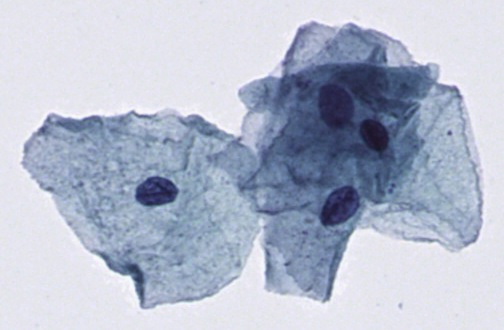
Papanicolaou-stained urine cytology from a healthy person.
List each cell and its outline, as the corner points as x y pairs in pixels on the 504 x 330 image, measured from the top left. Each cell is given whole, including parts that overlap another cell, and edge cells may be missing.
1. Superficial squamous cell: [239 90 239 99 246 107 276 116 266 145 266 154 275 165 300 174 321 189 361 194 463 250 478 236 483 223 484 187 480 143 474 120 463 96 436 83 426 65 403 44 374 28 347 25 310 61 291 71 263 79]
2. Superficial squamous cell: [300 28 290 38 288 55 281 71 276 133 285 145 301 157 305 175 320 202 332 214 347 223 370 227 389 236 458 251 450 229 444 190 430 159 426 130 418 104 416 60 411 48 396 37 371 32 356 25 311 22]
3. Superficial squamous cell: [442 67 427 63 404 68 392 62 374 62 292 72 233 141 214 153 214 159 234 188 248 202 269 211 302 206 331 228 351 230 367 219 394 188 399 147 395 134 397 136 427 104 437 87]
4. Superficial squamous cell: [383 44 355 71 340 70 299 79 292 89 283 124 275 137 254 156 243 171 243 196 260 213 263 221 263 273 267 289 275 298 333 302 334 281 352 238 371 208 401 181 409 164 422 151 428 139 424 111 419 105 408 104 401 99 400 89]
5. Superficial squamous cell: [50 115 26 141 22 167 39 186 51 194 64 221 86 249 104 260 116 273 133 278 138 301 143 308 152 309 166 303 196 301 212 296 232 283 244 271 260 231 262 214 262 167 256 153 246 143 199 115 182 115 174 109 163 109 151 115 122 113 108 117 92 115 83 119]
5 superficial squamous cells.